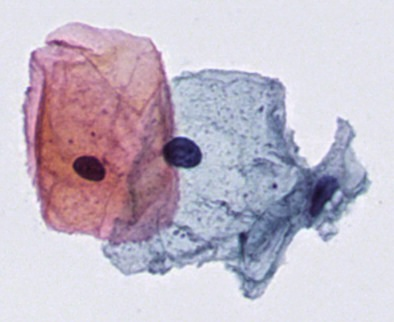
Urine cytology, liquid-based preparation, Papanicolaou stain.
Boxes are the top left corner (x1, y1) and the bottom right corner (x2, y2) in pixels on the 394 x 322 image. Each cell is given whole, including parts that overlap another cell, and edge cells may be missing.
1. Superficial squamous epithelial cell: x1=23, y1=23, x2=181, y2=245
2. Superficial squamous epithelial cell: x1=287, y1=116, x2=372, y2=243
3. Superficial squamous epithelial cell: x1=103, y1=69, x2=313, y2=299
In this view: 3 superficial squamous cells.